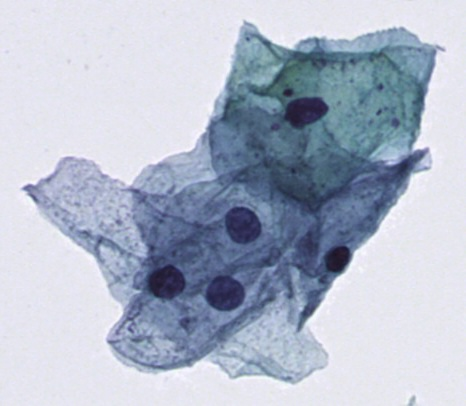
Touching or overlapping cells in a urine cytology slide.
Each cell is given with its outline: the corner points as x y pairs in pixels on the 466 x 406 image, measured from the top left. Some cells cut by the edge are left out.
Superficial squamous cell at [243 23 233 52 231 72 215 101 213 114 205 131 205 142 209 147 211 161 221 179 241 185 258 197 317 211 331 198 345 193 359 177 395 170 417 171 428 167 427 160 414 160 413 149 419 137 425 95 437 53 436 47 421 43 413 33 397 27 361 35 351 41 331 41 313 37 294 49 286 49 266 39 253 23]
Superficial squamous cell at [292 103 268 101 242 108 214 121 201 132 190 150 158 163 121 193 119 206 131 216 135 224 141 270 147 281 163 298 198 300 217 296 245 299 266 297 289 280 311 244 315 245 326 202 327 186 319 168 306 153 307 120]
Superficial squamous cell at [429 155 406 154 383 159 372 157 344 142 324 136 311 136 291 152 269 152 264 157 262 165 270 177 278 204 278 217 269 242 269 261 285 294 291 314 291 329 295 334 302 337 302 330 309 326 316 312 343 281 385 219 421 175 430 159]
Superficial squamous cell at [25 190 53 224 90 252 113 296 154 322 172 341 196 356 216 374 234 377 283 377 302 383 331 363 328 340 323 330 303 310 298 298 296 277 287 264 268 248 242 237 218 215 202 205 165 189 127 181 80 153 70 155 46 179]
Superficial squamous cell at [133 193 135 222 149 247 149 257 137 275 137 291 125 303 125 313 108 333 107 341 122 363 144 373 162 373 187 367 205 358 264 311 265 275 271 258 263 252 237 245 211 229 181 219 145 195]
In this view: 5 superficial squamous cells.